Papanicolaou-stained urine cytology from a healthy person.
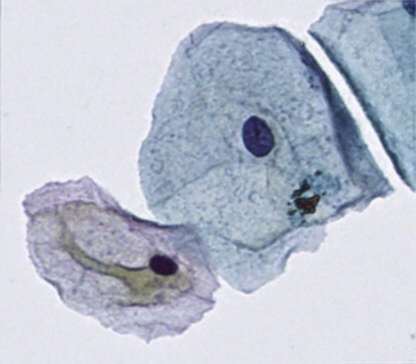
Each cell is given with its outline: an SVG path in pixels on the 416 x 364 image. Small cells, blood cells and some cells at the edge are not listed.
Superficial squamous epithelial cell at d="M211 22L195 28L174 53L152 109V128L140 147L138 174L149 211L168 228L179 252L210 268L238 291L250 294L283 273L294 252L315 250L324 238V226L328 222H334L349 212H359L373 199L390 195L392 184L370 156L356 120L314 56L306 50L303 41L280 26L256 28L234 22Z"
Superficial squamous epithelial cell at d="M27 195L22 209L28 217V254L37 273L52 284L68 308L94 317L101 325L115 332L137 336L147 342L185 333L214 308L216 290L220 282L210 264L208 245L195 227L186 224H159L154 220L140 218L124 209L115 197L87 177L72 182H50Z"
Cells identified: 2 superficial squamous cells.